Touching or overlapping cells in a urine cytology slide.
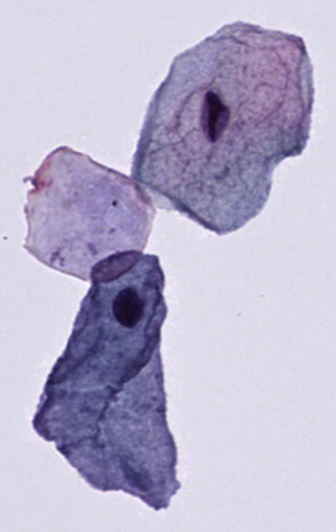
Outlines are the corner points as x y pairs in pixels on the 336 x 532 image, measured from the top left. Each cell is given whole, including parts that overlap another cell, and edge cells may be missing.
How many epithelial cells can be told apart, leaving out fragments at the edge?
In this view: 3 superficial squamous cells.
Superficial squamous epithelial cell at [293 34 265 30 244 22 233 22 222 26 216 34 173 59 166 80 150 100 132 160 132 178 156 208 177 211 216 234 231 233 255 217 270 196 272 171 282 159 299 155 306 146 310 134 314 72 305 43]
Superficial squamous epithelial cell at [52 150 36 170 36 186 26 196 24 214 28 230 24 247 36 260 62 274 94 284 114 284 136 266 147 248 156 216 153 200 138 182 69 146]
Superficial squamous epithelial cell at [124 250 100 260 95 266 90 279 92 284 80 302 72 335 44 385 32 425 37 433 55 445 96 490 134 494 155 509 164 510 180 486 176 474 178 450 168 427 164 370 160 359 160 329 166 316 164 274 158 257 136 250]